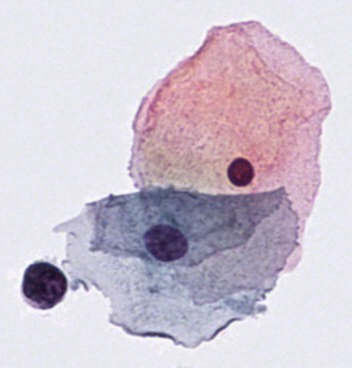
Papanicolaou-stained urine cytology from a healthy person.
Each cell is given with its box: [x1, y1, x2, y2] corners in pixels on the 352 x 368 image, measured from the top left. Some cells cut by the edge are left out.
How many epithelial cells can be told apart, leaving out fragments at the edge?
Cells identified: 2 superficial squamous cells.
1. Superficial squamous cell: [128, 20, 332, 264]
2. Superficial squamous cell: [55, 188, 304, 348]